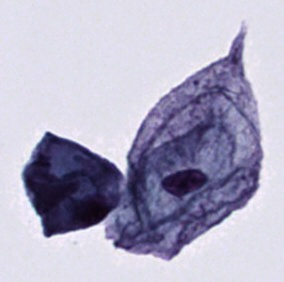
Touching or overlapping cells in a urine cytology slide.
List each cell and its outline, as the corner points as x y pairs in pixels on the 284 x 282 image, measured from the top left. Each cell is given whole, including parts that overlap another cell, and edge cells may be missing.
Superficial squamous epithelial cell at [244 27 236 36 230 53 194 73 163 96 142 121 142 127 130 149 126 181 104 224 106 239 122 251 134 255 155 255 160 259 172 259 184 245 242 208 257 191 264 153 256 100 242 66 242 50 246 40]
Superficial squamous epithelial cell at [46 134 32 151 22 171 24 190 34 211 42 217 44 235 55 237 99 225 122 199 124 179 120 169 86 147 56 137 53 133]
In this view: 2 superficial squamous cells.